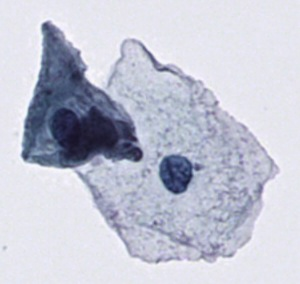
Touching or overlapping cells in a urine cytology slide.
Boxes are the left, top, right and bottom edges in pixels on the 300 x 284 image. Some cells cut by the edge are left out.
- left=20, top=20, right=144, bottom=168: superficial squamous cell
- left=79, top=38, right=278, bottom=264: superficial squamous cell
Cells identified: 2 superficial squamous cells.